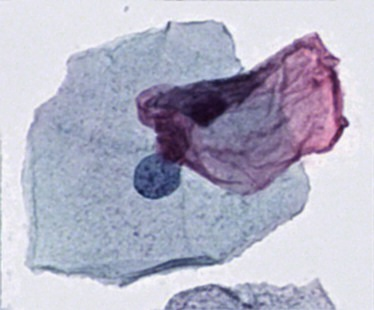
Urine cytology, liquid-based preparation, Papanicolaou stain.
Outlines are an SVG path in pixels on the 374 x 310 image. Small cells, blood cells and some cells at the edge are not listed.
1. Superficial squamous epithelial cell: d="M339 59L327 51L318 34L309 33L297 38L249 71H242L226 79L203 81L149 94L142 100L139 113L157 131L159 149L163 155L181 160L221 190L233 195H246L274 182L303 156L321 155L331 150L345 133L349 121L343 109L345 94L337 74Z"
2. Superficial squamous epithelial cell: d="M225 25L211 19L171 21L160 29L117 37L105 45L81 51L69 58L65 81L55 96L37 107L27 134L21 187L29 218V249L25 261L33 272L89 277L105 285L126 287L148 275H169L175 271L228 263L241 257L273 229L300 214L307 203L311 187L301 162L303 153L283 114L274 83L264 71H243L235 55L232 35Z"
2 superficial squamous cells.